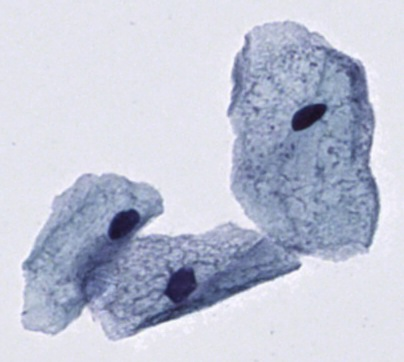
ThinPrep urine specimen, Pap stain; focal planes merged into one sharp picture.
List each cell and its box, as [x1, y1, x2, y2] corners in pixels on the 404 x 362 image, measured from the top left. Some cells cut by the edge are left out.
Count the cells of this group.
In this view: 3 superficial squamous cells.
Superficial squamous cells: [228, 21, 380, 261]; [20, 173, 164, 335]; [78, 223, 302, 341]